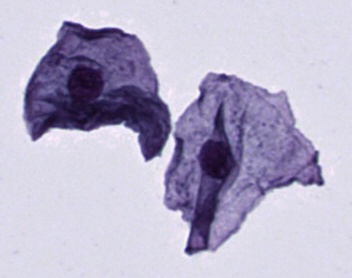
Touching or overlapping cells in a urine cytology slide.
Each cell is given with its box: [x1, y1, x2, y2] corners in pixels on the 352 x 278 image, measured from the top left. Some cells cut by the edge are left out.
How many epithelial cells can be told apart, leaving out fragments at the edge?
Cells identified: 2 superficial squamous cells.
- [24, 21, 172, 161]: superficial squamous cell
- [164, 73, 318, 255]: superficial squamous cell